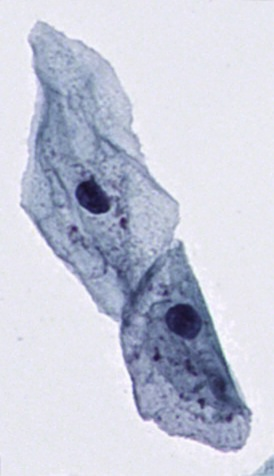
ThinPrep urine specimen, Pap stain; focal planes merged into one sharp picture.
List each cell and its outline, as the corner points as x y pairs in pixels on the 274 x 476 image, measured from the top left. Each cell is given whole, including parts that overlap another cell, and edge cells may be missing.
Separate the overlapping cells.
In this view: 2 superficial squamous cells.
Superficial squamous cell at [39 22 31 28 29 46 33 51 33 67 37 77 37 98 27 145 29 164 21 181 21 207 45 242 80 279 100 311 125 324 147 310 161 280 165 258 179 243 175 238 179 222 178 204 151 178 139 140 133 132 129 99 107 60 80 41 67 37 45 22]
Superficial squamous cell at [173 238 157 256 145 276 136 283 121 316 119 341 125 365 133 380 135 405 143 419 152 421 163 432 207 444 222 452 235 452 245 446 251 433 251 411 243 400 239 384 223 354 210 310 187 260 185 246]